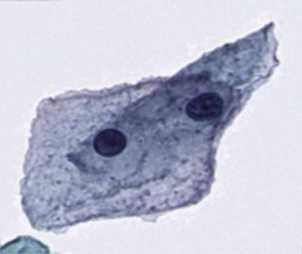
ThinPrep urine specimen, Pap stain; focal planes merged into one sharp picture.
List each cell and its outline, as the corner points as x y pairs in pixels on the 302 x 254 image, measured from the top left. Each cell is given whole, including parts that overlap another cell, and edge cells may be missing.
Superficial squamous cell at [274 27 265 25 245 38 213 49 169 79 156 80 140 98 122 110 113 124 115 139 113 142 98 146 92 155 74 156 73 160 78 168 88 176 118 189 140 189 157 183 175 183 207 191 215 174 215 157 219 141 245 103 260 86 269 81 279 67]
Superficial squamous cell at [194 86 178 74 168 79 143 79 135 85 116 85 101 91 69 91 41 100 32 121 29 147 23 163 23 179 19 185 21 205 32 226 40 231 63 233 78 223 95 219 138 217 155 221 169 211 191 207 205 198 215 179 217 148 221 133 205 123]
2 superficial squamous cells.